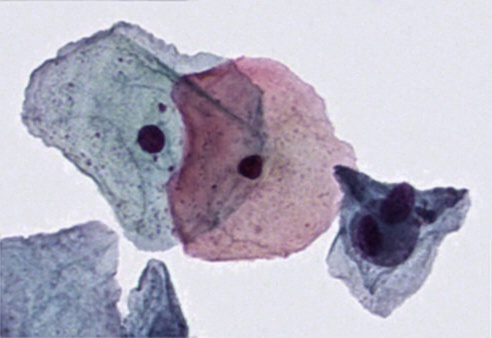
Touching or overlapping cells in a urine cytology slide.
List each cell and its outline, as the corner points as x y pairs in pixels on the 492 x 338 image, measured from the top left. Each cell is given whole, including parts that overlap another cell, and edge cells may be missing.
Superficial squamous cell at [120 21 106 31 64 45 50 61 42 63 30 75 20 117 24 127 34 137 63 152 80 171 94 180 110 204 118 225 135 246 149 253 162 253 180 243 190 245 226 225 252 197 266 171 270 152 262 87 238 61 228 61 214 55 185 57 172 45 160 41 138 25]
Superficial squamous cell at [280 62 264 57 222 60 207 70 178 78 172 87 172 99 184 125 186 145 182 163 168 185 166 201 178 243 190 258 216 263 282 259 306 249 320 237 340 209 342 188 339 176 342 171 353 168 356 155 347 142 339 140 335 135 321 96]
Superficial squamous cell at [337 162 333 165 332 172 342 194 342 218 339 232 326 259 327 271 330 276 345 283 368 311 387 320 417 295 429 278 446 235 463 225 466 219 471 190 457 188 447 191 436 187 420 187 411 182 383 180 353 165]
3 superficial squamous cells.